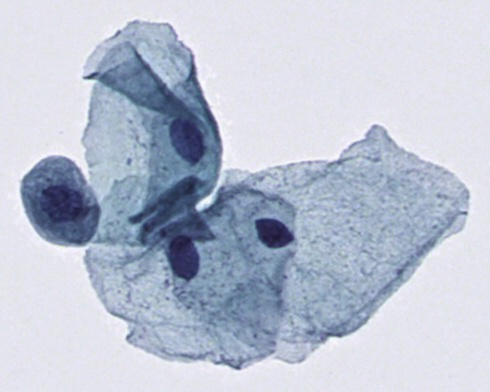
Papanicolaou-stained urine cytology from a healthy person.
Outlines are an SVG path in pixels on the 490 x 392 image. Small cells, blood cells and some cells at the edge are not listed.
Superficial squamous epithelial cell at d="M135 21L117 36L98 45L85 64L83 74L95 86L89 104V120L81 142L89 180L101 198L103 225L114 235L123 234L131 240L146 243L165 222L193 208L216 186L221 172L223 145L217 123L203 98L191 51L179 42L175 30L163 22Z"
Superficial squamous epithelial cell at d="M47 157L34 165L21 182L23 208L33 228L44 240L59 246L80 248L95 236L101 216L99 200L78 165L64 156Z"
Superficial squamous epithelial cell at d="M469 192L452 173L401 150L389 138L384 128L373 126L363 138L343 150L339 160L295 162L257 172L231 170L223 176L222 186L204 211L191 210L184 196L170 193L155 200L151 213L154 218H165L166 221L157 240L167 253L171 294L177 309L210 330L231 333L252 347L261 358L275 356L277 360L287 364H299L308 359L329 338L347 336L364 325L382 303L407 282L441 240L462 229L467 221Z"
Superficial squamous epithelial cell at d="M282 206L250 184L223 187L203 212L182 206L171 194L156 198L151 202L134 239L107 240L97 235L86 250L85 267L93 289L109 312L130 324L127 341L134 347L171 362L202 360L243 370L273 354L285 318L283 287L295 250V238Z"
4 superficial squamous cells.